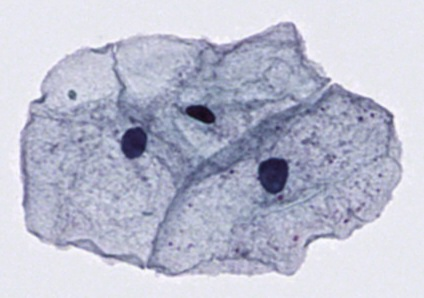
Touching or overlapping cells in a urine cytology slide.
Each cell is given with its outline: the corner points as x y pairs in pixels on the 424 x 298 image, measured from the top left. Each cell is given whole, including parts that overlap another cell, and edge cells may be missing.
1. Superficial squamous cell: [291 24 282 24 266 34 221 48 197 46 187 39 153 37 123 41 97 52 76 51 59 60 45 80 43 96 31 103 31 116 22 131 22 157 26 178 24 207 30 234 50 244 100 255 126 265 152 267 159 250 166 214 184 185 200 175 225 168 289 137 315 113 327 97]
2. Superficial squamous cell: [392 113 367 97 354 95 340 85 330 84 316 97 262 118 252 129 199 164 164 217 152 241 148 267 168 277 222 273 294 274 303 265 308 246 312 241 346 239 358 227 374 221 387 206 402 179 402 147 396 135]
In this view: 2 superficial squamous cells.